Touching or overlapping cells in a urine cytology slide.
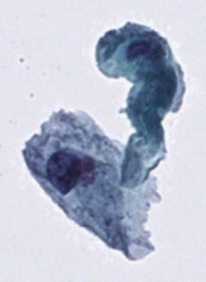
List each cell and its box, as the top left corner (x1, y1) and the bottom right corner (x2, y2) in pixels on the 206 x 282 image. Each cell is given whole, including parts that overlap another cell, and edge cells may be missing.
Superficial squamous cells: x1=95, y1=23, x2=183, y2=115; x1=125, y1=74, x2=177, y2=148; x1=121, y1=131, x2=166, y2=188; x1=23, y1=111, x2=161, y2=261
Cells identified: 4 superficial squamous cells.